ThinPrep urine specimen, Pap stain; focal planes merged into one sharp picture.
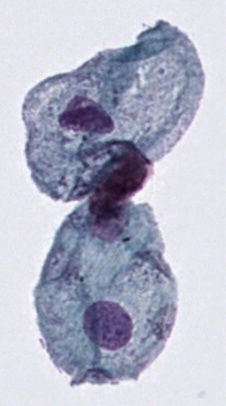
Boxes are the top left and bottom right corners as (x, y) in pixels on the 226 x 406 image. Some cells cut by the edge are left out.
- (21, 21), (205, 201): superficial squamous epithelial cell
- (93, 145), (153, 223): urothelial cell
- (33, 193), (178, 385): superficial squamous epithelial cell
2 superficial squamous cells and 1 urothelial cell.